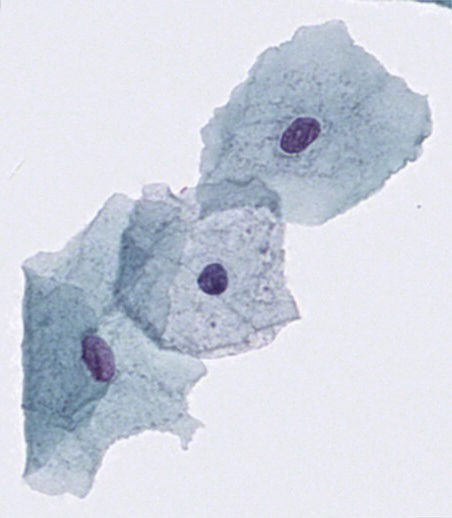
Touching or overlapping cells in a urine cytology slide.
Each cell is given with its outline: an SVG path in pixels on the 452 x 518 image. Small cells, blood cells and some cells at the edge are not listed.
- d="M428 102L420 94L410 91L401 78L388 74L373 56L356 46L342 22L328 21L320 25L300 27L290 41L266 49L257 58L247 79L233 91L230 102L216 109L210 123L203 127L200 132L204 143L200 157V181L194 189H189V193L199 211L205 215L248 209L266 213L281 223L315 227L381 190L389 177L400 171L406 163L420 157L422 143L432 131Z": superficial squamous epithelial cell
- d="M262 182L252 179L202 181L192 189H180L176 193L162 183L146 185L143 188L142 196L135 202L120 237L114 272V298L126 317L162 349L198 359L230 357L268 345L280 329L299 317L298 305L289 291L284 275L286 223L280 200L275 192Z": superficial squamous epithelial cell
- d="M170 197H143L135 201L124 193H116L106 201L92 223L78 233L64 250L58 253H39L22 263L26 278L22 299V408L27 451L23 479L34 491L48 495L69 493L86 497L93 486L104 453L118 439L132 437L140 431H166L178 435L181 445L186 447L198 429L199 421L188 409V393L203 377L206 365L194 353L196 327L190 306L186 302L177 303L174 297V289L186 267L188 223L178 203Z": superficial squamous epithelial cell
3 superficial squamous cells.